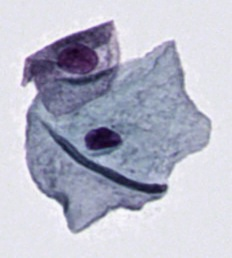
Papanicolaou-stained urine cytology from a healthy person.
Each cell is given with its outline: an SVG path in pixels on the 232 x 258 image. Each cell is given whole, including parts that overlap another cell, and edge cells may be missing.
Superficial squamous epithelial cell at d="M111 21L70 34L42 48L24 61L23 83L35 86L41 100L55 114L70 115L102 95L109 87L112 74L120 64L122 56L116 29Z"
Superficial squamous epithelial cell at d="M174 41H164L148 55L134 61H124L112 69L58 77L40 87L38 97L29 106L26 114V161L30 175L42 193L62 205L71 232L84 231L112 211H136L162 198L168 192V175L175 164L208 145L212 123L188 97L178 47Z"
In this view: 2 superficial squamous cells.